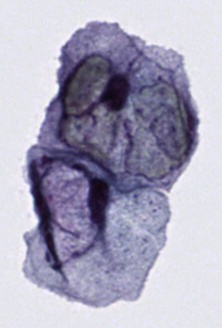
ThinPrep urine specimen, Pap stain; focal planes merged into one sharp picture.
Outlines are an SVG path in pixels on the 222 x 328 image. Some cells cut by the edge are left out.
1. Superficial squamous epithelial cell: d="M91 22L72 35L59 54V91L45 111V122L39 131V142L55 154L79 162L92 175L109 182L121 194H134L147 188L165 192L175 184L199 143V110L191 96L183 57L175 50L149 46L139 36L125 34L113 22Z"
2. Superficial squamous epithelial cell: d="M31 147L25 156L23 172L31 189L33 209L39 221L25 235L27 256L23 264L24 274L41 288H47L71 302L95 308H104L119 300L136 301L142 294L148 273L167 240L165 230L171 218L169 198L135 178L112 177L93 154L55 150L43 144Z"
2 superficial squamous cells.